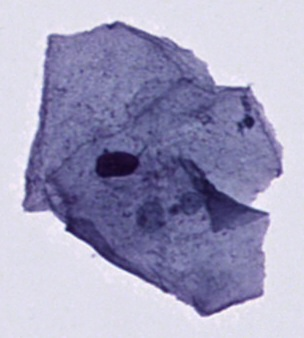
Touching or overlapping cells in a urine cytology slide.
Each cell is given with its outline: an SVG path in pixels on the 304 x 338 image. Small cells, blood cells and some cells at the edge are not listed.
Superficial squamous cell at d="M50 35L37 130L21 187L23 213L33 217L119 219L201 237L234 222L282 176L285 164L284 147L270 125L267 107L258 92L246 86L221 87L213 79L209 64L193 55L178 39L153 35L119 23L102 24L65 36Z"
Superficial squamous cell at d="M49 175L46 190L60 215L64 231L98 252L104 259L204 320L242 303L258 301L267 293L270 275L265 258V239L270 226L269 212L231 197L204 170L190 161L162 153L80 157L60 164Z"
2 superficial squamous cells.